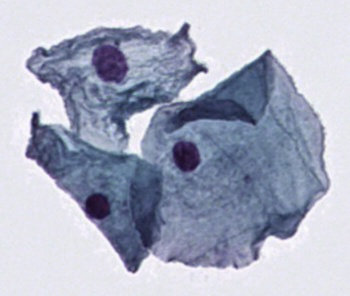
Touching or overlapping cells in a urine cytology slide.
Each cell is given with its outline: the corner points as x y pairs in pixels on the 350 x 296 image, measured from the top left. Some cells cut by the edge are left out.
Superficial squamous cell at [206 72 206 67 193 58 195 45 189 35 187 22 175 34 163 30 152 32 139 25 128 29 106 29 96 25 87 32 62 40 50 49 38 46 24 62 37 80 43 81 52 91 59 93 70 119 68 134 75 146 90 158 119 163 124 158 129 145 126 122 142 111 170 104 194 77]
Superficial squamous cell at [271 53 260 55 257 60 197 99 178 100 162 105 149 123 141 140 142 158 131 179 131 214 144 244 159 260 178 262 195 268 241 270 259 258 261 244 267 236 284 240 294 236 311 206 328 192 330 180 323 160 325 130 311 104 298 92 278 59]
Superficial squamous cell at [33 118 25 147 26 158 42 167 61 190 80 203 88 218 101 230 130 271 137 272 159 234 161 174 158 169 139 156 129 152 107 152 87 143 63 126 45 124 37 117]
Cells identified: 3 superficial squamous cells.